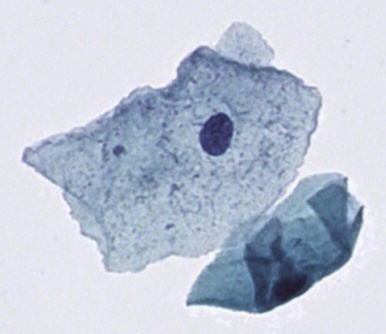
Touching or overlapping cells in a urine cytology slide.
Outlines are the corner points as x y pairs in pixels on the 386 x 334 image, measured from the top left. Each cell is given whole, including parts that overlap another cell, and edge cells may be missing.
Superficial squamous epithelial cell at [320 90 304 84 299 77 271 65 245 64 223 55 217 49 197 47 179 63 175 78 160 89 140 87 89 125 52 135 29 146 21 159 60 186 84 235 97 243 104 268 111 273 139 273 149 263 163 257 201 257 209 251 241 243 260 230 273 205 289 191 299 175 323 104]
Superficial squamous epithelial cell at [346 179 339 173 321 173 305 177 295 187 295 191 275 207 274 212 266 217 241 223 194 283 187 295 187 305 209 305 245 313 267 313 306 293 320 279 343 267 352 255 363 227 363 206 349 192]
In this view: 2 superficial squamous cells.